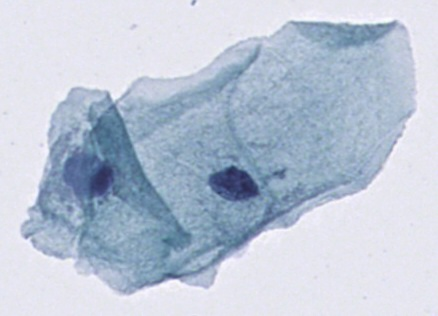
Touching or overlapping cells in a urine cytology slide.
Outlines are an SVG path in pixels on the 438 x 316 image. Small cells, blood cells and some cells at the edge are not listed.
1. Superficial squamous cell: d="M406 28L399 22H289L272 36L250 38L233 45L216 57L211 65L196 74L183 78L142 76L133 81L122 97L99 108L95 114L93 143L107 168V189L98 200L91 222L83 233L77 255L78 270L85 274H97L104 283L121 294H133L145 286L159 284L168 278H178L197 288H208L215 280L219 264L233 254L243 252L261 232L289 228L309 210L355 194L367 187L382 170L385 160L402 135L408 118L415 110V64Z"
2. Superficial squamous cell: d="M72 90L67 100L58 105L51 116L48 155L37 184L34 206L27 211L29 223L20 230L22 237L31 240L32 246L63 259H105L131 268L160 264L171 250L187 249L192 235L169 214L148 182L122 116L109 93L91 88Z"
Cells identified: 2 superficial squamous cells.